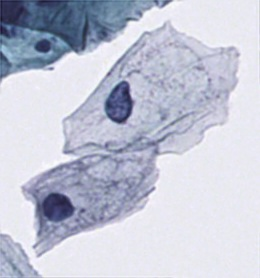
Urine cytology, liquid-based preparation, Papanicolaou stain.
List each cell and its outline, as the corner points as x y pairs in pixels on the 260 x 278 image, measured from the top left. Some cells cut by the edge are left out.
- [239 51 234 47 206 47 180 33 169 23 146 32 119 58 92 95 65 119 62 124 64 155 83 161 94 169 124 171 136 163 154 160 162 153 187 151 199 143 208 129 221 125 228 119 228 97 236 87]: superficial squamous epithelial cell
- [153 152 146 149 119 153 91 151 88 155 64 161 29 180 22 189 22 195 34 203 35 253 41 255 68 237 124 220 142 209 158 181 156 157]: superficial squamous epithelial cell
Cells identified: 2 superficial squamous cells.